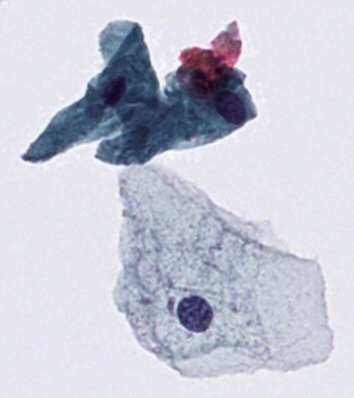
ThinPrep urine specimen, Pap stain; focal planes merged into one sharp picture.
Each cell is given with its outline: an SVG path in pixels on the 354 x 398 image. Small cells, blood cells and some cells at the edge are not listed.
Superficial squamous cell at d="M236 19L215 37L211 47H184L178 50L175 80L183 92L207 99L214 96L230 77L242 46Z"
Superficial squamous cell at d="M139 24L135 21H113L104 28L99 36V47L107 63L106 67L92 79L84 98L58 112L51 119L47 128L24 153L25 160L43 163L74 146L109 137L123 127L125 114L129 110L148 105L159 97V81L151 65Z"
Superficial squamous cell at d="M166 74V86L206 122L205 146L216 139L247 129L259 117L254 101L245 87L246 73L236 65L192 54Z"
Superficial squamous cell at d="M163 79L157 104V121L167 147L174 150H190L210 145L222 133L227 120L226 113L199 91Z"
Superficial squamous cell at d="M185 114L167 98L140 90L135 103L121 118L114 132L95 148L94 156L113 164L149 162L157 155L163 158L184 137Z"
Superficial squamous cell at d="M122 170L119 175V196L123 206V226L119 233L121 272L114 287L113 299L115 307L125 315L143 347L184 377H222L253 373L259 369L293 371L329 359L333 349V331L327 319L325 279L316 260L297 257L277 244L273 226L269 221H250L217 207L201 189L171 170L159 165H133Z"
6 superficial squamous cells.